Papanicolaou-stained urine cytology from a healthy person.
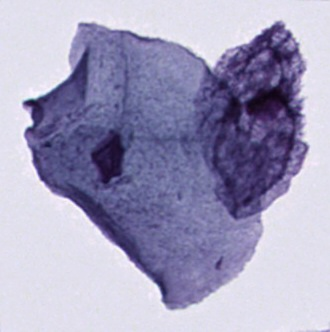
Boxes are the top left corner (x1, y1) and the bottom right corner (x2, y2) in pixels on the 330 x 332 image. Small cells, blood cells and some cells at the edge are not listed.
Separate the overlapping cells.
Cells identified: 2 superficial squamous cells.
Superficial squamous epithelial cell at x1=192, y1=22, x2=309, y2=220
Superficial squamous epithelial cell at x1=23, y1=22, x2=263, y2=310